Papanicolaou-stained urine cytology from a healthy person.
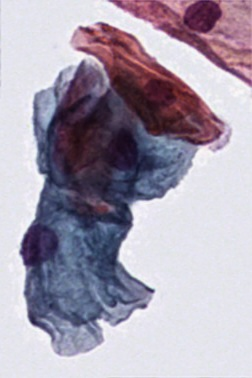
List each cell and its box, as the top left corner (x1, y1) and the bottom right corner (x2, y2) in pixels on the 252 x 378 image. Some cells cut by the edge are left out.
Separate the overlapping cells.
Cells identified: 3 superficial squamous cells.
Superficial squamous epithelial cell at x1=70, y1=23, x2=232, y2=151
Superficial squamous epithelial cell at x1=35, y1=59, x2=198, y2=205
Superficial squamous epithelial cell at x1=20, y1=171, x2=153, y2=355